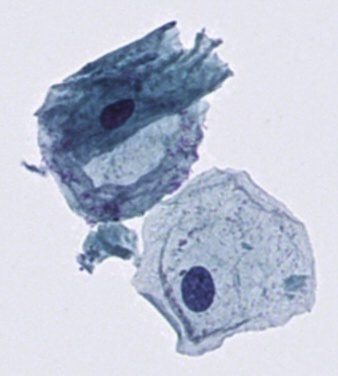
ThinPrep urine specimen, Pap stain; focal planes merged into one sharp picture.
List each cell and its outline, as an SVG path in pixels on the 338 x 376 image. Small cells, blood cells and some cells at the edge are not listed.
1. Superficial squamous epithelial cell: d="M174 22H167L143 39L116 50L101 60L93 61L60 84L51 86L47 98L35 114L39 126L37 143L43 154L46 170L57 180L69 208L90 224L127 220L146 213L163 196L175 192L187 180L197 160V151L203 140V119L207 114L205 96L221 86L230 77L231 70L218 58L215 47L208 41L191 50H185L179 42V30Z"
2. Superficial squamous epithelial cell: d="M243 170L207 169L186 183L178 193L167 200H161L143 222V250L133 276L135 290L168 319L177 333V350L186 356H202L219 348L234 334L279 328L293 317L309 312L315 305L317 271L307 230L281 202L260 189Z"
Cells identified: 2 superficial squamous cells.